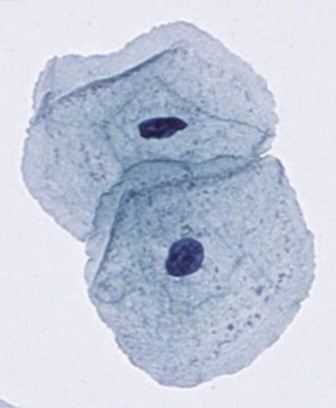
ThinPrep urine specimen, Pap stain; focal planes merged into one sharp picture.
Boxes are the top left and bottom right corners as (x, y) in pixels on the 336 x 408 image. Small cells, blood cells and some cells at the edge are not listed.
Superficial squamous epithelial cell at (22, 23), (277, 238)
Superficial squamous epithelial cell at (84, 154), (314, 388)
2 superficial squamous cells.